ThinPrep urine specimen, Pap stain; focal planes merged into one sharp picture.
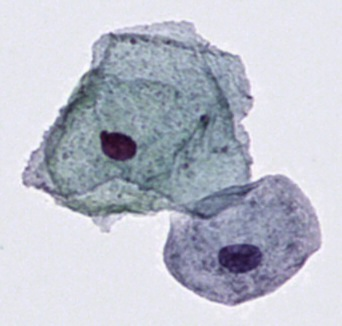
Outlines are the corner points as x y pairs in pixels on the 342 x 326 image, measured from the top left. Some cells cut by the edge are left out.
Superficial squamous epithelial cell at [191 22 162 21 107 33 96 40 90 69 80 79 67 104 59 112 57 121 45 133 39 149 27 161 27 167 21 174 24 186 49 193 67 209 91 215 104 229 109 229 116 217 123 213 152 215 171 209 209 217 240 201 253 178 253 161 249 152 251 137 239 125 253 109 251 85 240 58 206 42 195 31]
Superficial squamous epithelial cell at [301 189 286 176 270 175 254 183 235 185 204 195 187 208 175 210 171 216 169 235 163 248 166 269 181 285 214 303 240 305 273 293 299 273 321 246 321 229 317 214]
2 superficial squamous cells.